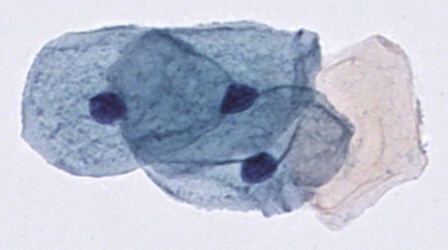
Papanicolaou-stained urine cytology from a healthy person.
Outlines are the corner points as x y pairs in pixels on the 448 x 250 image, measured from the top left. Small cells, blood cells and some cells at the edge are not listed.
1. Superficial squamous cell: [315 32 308 29 295 32 281 31 254 21 207 23 181 29 136 29 126 39 121 52 110 64 106 80 122 107 120 127 124 143 137 163 143 167 214 167 246 159 284 138 314 98 312 83 322 64 320 41]
2. Superficial squamous cell: [226 73 214 61 200 55 170 29 145 29 137 25 123 25 82 33 66 33 46 43 30 67 22 99 22 137 50 164 81 177 122 175 141 165 173 161 183 157 198 141 213 132 224 117 228 93]
3. Superficial squamous cell: [380 35 353 45 332 59 320 75 320 88 293 87 268 93 248 114 252 122 270 129 275 135 284 134 286 136 282 161 284 181 291 189 308 196 310 205 323 225 332 231 344 229 371 208 388 189 418 178 428 166 428 154 422 144 422 107 414 92 412 67 406 53 396 43]
4. Superficial squamous cell: [354 127 347 116 336 109 324 93 304 83 268 89 252 103 238 109 217 113 208 119 166 129 144 126 136 121 133 114 129 114 124 123 126 138 145 172 160 189 175 200 204 209 262 211 270 217 314 203 318 191 342 171 347 162 354 138]
Cells identified: 4 superficial squamous cells.